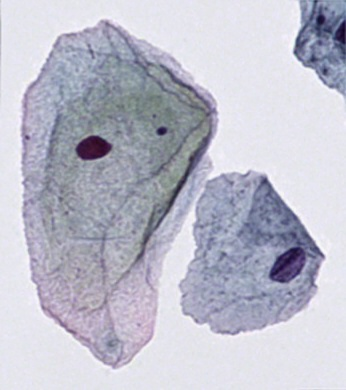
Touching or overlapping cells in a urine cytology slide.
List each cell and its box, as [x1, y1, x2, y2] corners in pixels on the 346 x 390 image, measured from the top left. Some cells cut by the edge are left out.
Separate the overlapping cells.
2 superficial squamous cells.
- [21, 19, 217, 367]: superficial squamous epithelial cell
- [179, 171, 323, 335]: superficial squamous epithelial cell